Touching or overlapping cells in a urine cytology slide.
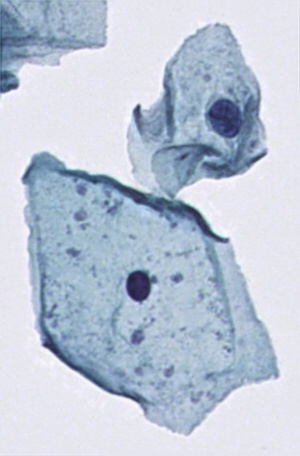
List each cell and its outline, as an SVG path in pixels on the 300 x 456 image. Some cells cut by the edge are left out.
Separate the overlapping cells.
2 superficial squamous cells.
- d="M224 24L204 26L186 38L164 70V92L154 106H138L134 111L132 125L128 130V152L134 175L138 178L152 177L162 194L176 196L184 187L203 178L239 176L268 151L266 131L260 119L258 80L247 66L232 30Z": superficial squamous cell
- d="M36 154L22 175V182L26 191L24 216L30 229L28 253L32 305L36 314V330L43 345L66 366L80 372L102 390L126 396L138 403L150 422L178 434H190L232 390L246 384L273 380L279 376L272 340L266 326L256 316L246 280L236 262L234 248L229 239L216 235L199 211L185 202L124 186L105 174L70 170L49 152Z": superficial squamous cell